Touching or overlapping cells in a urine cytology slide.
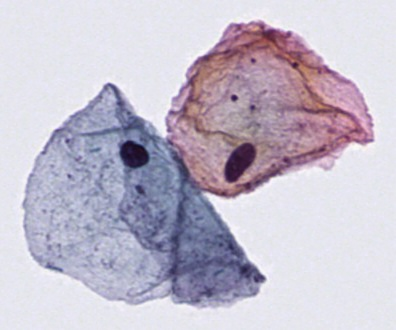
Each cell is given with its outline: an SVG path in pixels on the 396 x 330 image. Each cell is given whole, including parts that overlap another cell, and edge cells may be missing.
- d="M260 20L232 23L224 29L220 41L187 69L186 82L173 99L166 117L170 152L187 179L201 192L226 199L254 193L270 179L307 167L332 169L338 155L351 144L370 145L374 140V124L360 89L350 79L329 68L302 37L292 31L274 29Z": superficial squamous epithelial cell
- d="M61 122L37 156L25 183L24 233L29 253L37 263L49 271L61 272L107 300L123 302L127 306L165 299L191 310H228L238 302L260 293L262 285L267 281L266 276L242 253L236 238L218 216L206 190L186 160L154 126L137 117L120 88L107 83L85 108Z": superficial squamous epithelial cell
In this view: 2 superficial squamous cells.